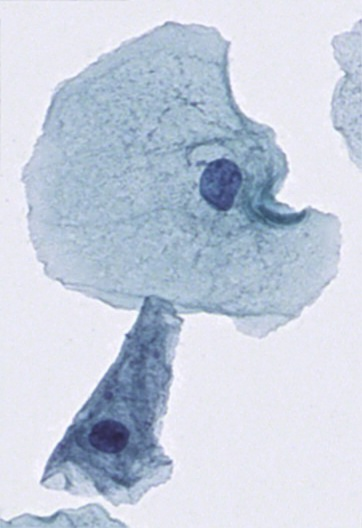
Urine cytology, liquid-based preparation, Papanicolaou stain.
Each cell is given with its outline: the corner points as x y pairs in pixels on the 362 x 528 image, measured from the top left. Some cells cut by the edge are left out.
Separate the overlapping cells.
Cells identified: 2 superficial squamous cells.
- [166 22 100 57 79 75 61 82 56 88 33 155 23 168 31 242 45 268 45 274 75 292 93 296 122 310 144 310 149 306 165 306 180 314 223 314 231 316 241 331 261 338 299 316 300 311 314 302 335 278 341 250 340 222 337 217 312 208 295 212 275 198 288 173 287 158 275 141 271 128 249 120 237 108 229 82 229 44 225 38 209 26]: superficial squamous cell
- [165 299 152 298 142 308 137 322 129 330 121 346 119 356 76 414 49 457 41 478 43 487 61 490 77 498 101 496 115 506 128 506 138 503 149 488 165 483 171 477 173 460 162 448 161 426 173 380 173 358 183 323 180 315]: superficial squamous cell